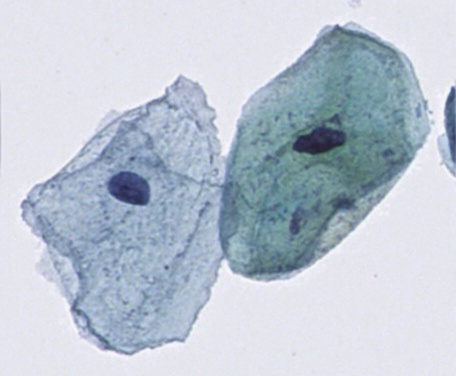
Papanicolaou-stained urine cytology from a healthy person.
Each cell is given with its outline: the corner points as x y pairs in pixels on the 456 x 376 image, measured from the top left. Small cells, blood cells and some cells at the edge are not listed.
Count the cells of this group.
Cells identified: 2 superficial squamous cells.
Superficial squamous epithelial cell at [354 22 323 28 315 43 292 66 250 96 243 106 226 160 226 182 222 192 218 234 229 268 244 278 260 282 286 280 318 262 338 246 394 188 432 130 430 112 409 59 397 48]
Superficial squamous epithelial cell at [178 76 160 98 155 98 144 106 126 112 109 113 77 157 58 174 34 186 21 206 23 220 47 246 38 263 39 272 49 277 70 302 71 315 81 336 106 352 136 354 146 348 185 341 194 326 194 320 210 298 212 284 224 261 226 242 242 218 238 192 228 182 222 142 216 126 216 112 207 102 204 90 194 80]